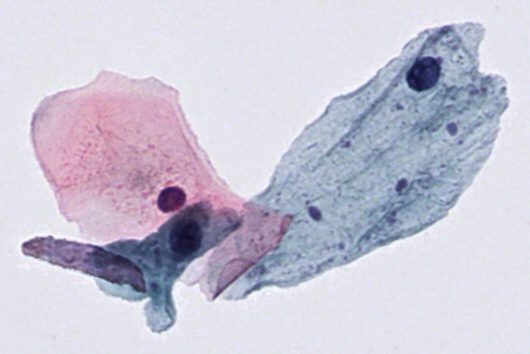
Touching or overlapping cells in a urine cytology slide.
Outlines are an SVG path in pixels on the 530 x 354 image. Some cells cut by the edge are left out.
- d="M480 25H446L421 32L408 42L399 57L388 62L361 89L333 100L327 111L293 141L278 163L266 189L246 205L237 231L219 248L225 257L223 296L233 297L234 288L240 283L251 291L262 287H293L333 267L348 264L379 247L421 232L449 213L488 159L499 130V118L509 103L504 78L501 75L482 73L477 68V47L483 37Z": superficial squamous epithelial cell
- d="M40 102L29 127L35 158L53 189L62 215L77 225L79 233L87 242L95 245L151 243L190 261L220 243L239 225L245 211L244 200L219 177L183 113L181 97L175 88L153 77L129 79L113 71H102L86 86L53 94Z": superficial squamous epithelial cell
- d="M296 216L269 210L256 202L237 203L209 220L187 240L173 262V281L183 287H199L208 300L217 303L221 293L239 277L279 250Z": superficial squamous epithelial cell
- d="M224 213L210 207L195 206L173 216L160 230L146 239H119L97 246L53 237H37L24 242L21 251L29 257L43 259L63 269L93 275L99 289L109 297L130 301L146 300L145 319L150 329L163 333L173 325L177 317L173 301V287L177 279L209 247L210 234Z": superficial squamous epithelial cell
In this view: 4 superficial squamous cells.